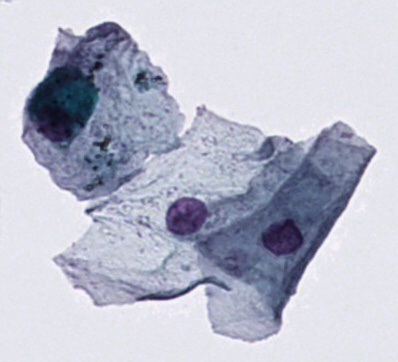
Touching or overlapping cells in a urine cytology slide.
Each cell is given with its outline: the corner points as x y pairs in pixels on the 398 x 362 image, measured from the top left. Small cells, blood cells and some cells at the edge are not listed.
Superficial squamous epithelial cell at [113 22 97 24 83 37 77 37 64 27 57 31 49 69 40 84 31 91 23 113 25 145 33 151 37 163 49 171 53 183 80 201 92 201 123 187 141 171 151 154 175 149 185 125 185 118 170 95 166 74 151 63 126 30]
Superficial squamous epithelial cell at [304 147 281 135 267 137 256 127 228 121 214 114 211 109 202 107 195 115 193 123 169 149 150 154 142 164 125 174 111 191 101 193 84 204 83 210 91 221 91 227 84 236 53 260 69 283 85 292 99 307 175 299 204 283 224 281 233 259 256 245 264 231 280 216 279 200 285 187 292 182 305 162]
Superficial squamous epithelial cell at [350 126 336 123 316 136 308 148 294 147 274 160 261 173 256 186 257 191 267 195 265 203 244 217 214 229 201 239 199 253 207 284 207 312 211 328 216 334 245 343 257 343 278 333 282 309 296 291 305 269 349 205 353 192 375 155 375 149 357 137]
In this view: 3 superficial squamous cells.